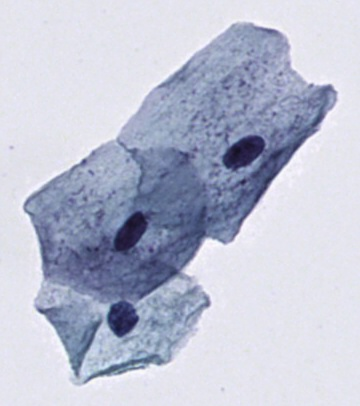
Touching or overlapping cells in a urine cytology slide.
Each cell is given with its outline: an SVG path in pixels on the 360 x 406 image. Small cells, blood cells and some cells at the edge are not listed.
1. Superficial squamous cell: d="M251 23H237L217 36L173 76L158 85L145 98L118 135L119 143L131 153L138 165V197L141 207L150 219L165 229L208 235L223 244L234 241L243 221L295 150L316 133L338 100V93L332 85H311L292 69L290 45L280 31Z"
2. Superficial squamous cell: d="M109 141L96 147L82 163L34 191L24 201V211L36 229L42 253V269L48 282L99 301H140L182 273L198 252L206 237V191L201 173L191 158L170 147L130 149L120 141Z"
3. Superficial squamous cell: d="M170 248L144 253L110 245L66 247L44 261L46 281L36 296L34 307L51 322L62 339L68 353L70 377L74 384L84 385L96 377H113L150 365H166L184 349L198 328L200 318L210 304V298L192 277L182 271Z"
3 superficial squamous cells.